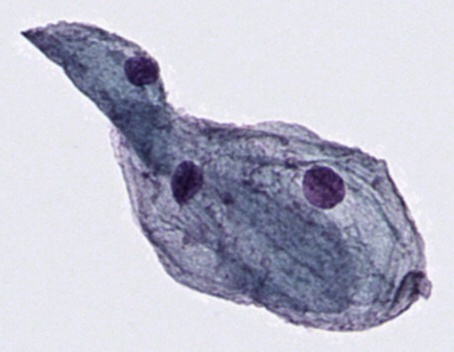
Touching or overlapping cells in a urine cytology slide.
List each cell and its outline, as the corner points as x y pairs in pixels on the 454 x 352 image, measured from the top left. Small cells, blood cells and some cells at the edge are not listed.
- [21 30 22 35 49 61 64 70 69 80 124 136 142 165 157 174 171 174 168 155 171 112 158 65 148 51 111 30 73 21]: superficial squamous cell
- [110 102 113 121 109 131 125 167 128 186 150 244 175 280 208 294 257 307 308 312 344 311 352 299 352 276 346 240 338 223 299 188 295 151 290 143 258 129 226 126 159 104 131 102 123 97 116 97]: superficial squamous cell
- [205 129 202 186 220 227 220 271 232 285 288 321 314 330 337 333 381 329 410 311 418 301 431 293 425 237 412 219 409 206 400 195 383 159 341 143 319 138 293 122 283 120 262 121 245 126 211 126]: superficial squamous cell
Cells identified: 3 superficial squamous cells.